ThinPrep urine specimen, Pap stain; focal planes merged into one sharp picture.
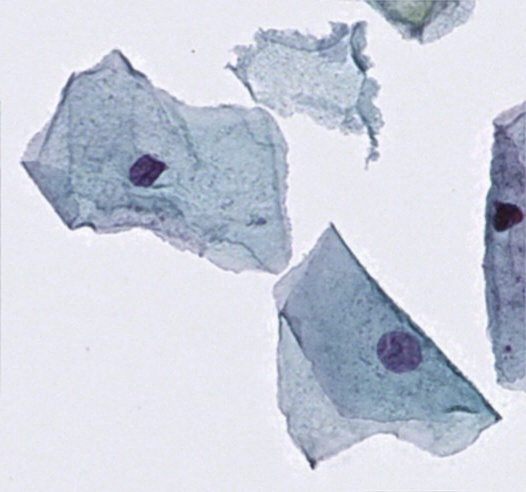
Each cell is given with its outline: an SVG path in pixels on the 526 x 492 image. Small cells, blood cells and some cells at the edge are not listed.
1. Superficial squamous cell: d="M68 79L53 118L32 138L21 162L49 204L69 228H91L99 234H115L133 228H145L171 246L199 254L230 272L281 274L289 266L293 256L291 222L285 209L289 183V150L270 113L262 108H245L236 104H219L205 108L183 104L156 89L148 77L134 69L126 56L117 50L111 51L97 66L77 72Z"
2. Superficial squamous cell: d="M328 227L312 251L282 276L273 288V300L281 321L277 346V404L287 418L291 440L315 466L369 434L389 432L399 439L413 442L434 456H453L469 447L484 430L499 423L502 415L410 314L382 289L357 260L337 229Z"
2 superficial squamous cells.